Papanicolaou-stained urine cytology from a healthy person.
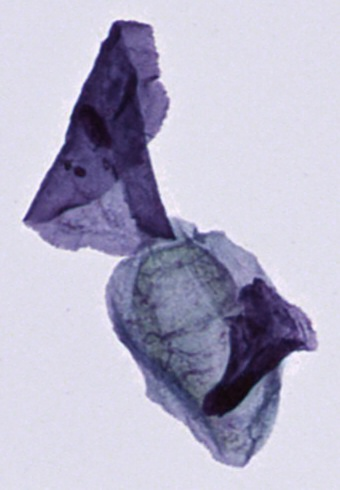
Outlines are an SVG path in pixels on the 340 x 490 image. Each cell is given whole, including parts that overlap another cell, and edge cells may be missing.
1. Superficial squamous cell: d="M117 21L112 25L98 51L94 67L73 109L64 144L42 180L24 217V224L57 248L88 247L116 257H129L151 245H168L184 241L186 236L177 232L166 217L146 147L161 129L170 108V99L160 81L154 30L147 23L139 21Z"
2. Superficial squamous cell: d="M120 261L109 277L104 300L115 333L144 375L147 396L171 415L184 421L213 458L232 467L248 465L265 446L276 424L282 391V363L288 355L296 351H315L318 347V339L309 319L301 310L277 294L272 281L255 256L234 244L222 231H210L189 241L152 247L138 257Z"
Cells identified: 2 superficial squamous cells.